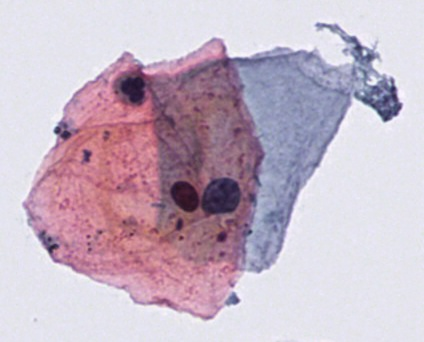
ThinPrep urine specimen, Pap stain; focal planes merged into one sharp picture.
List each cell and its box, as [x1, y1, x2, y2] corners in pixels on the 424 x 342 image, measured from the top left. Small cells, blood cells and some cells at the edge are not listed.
1. Superficial squamous cell: [146, 47, 356, 273]
2. Superficial squamous cell: [27, 35, 266, 320]
In this view: 2 superficial squamous cells.